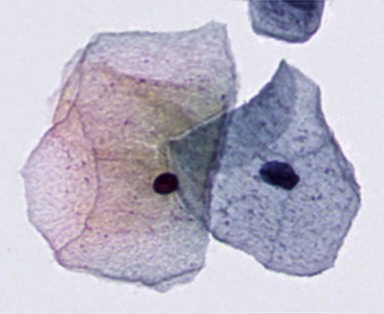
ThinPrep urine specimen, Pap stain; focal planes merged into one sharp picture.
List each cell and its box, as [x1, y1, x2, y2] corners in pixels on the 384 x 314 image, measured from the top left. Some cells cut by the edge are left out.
Superficial squamous cells: [22, 21, 240, 293]; [166, 62, 362, 277]
2 superficial squamous cells.